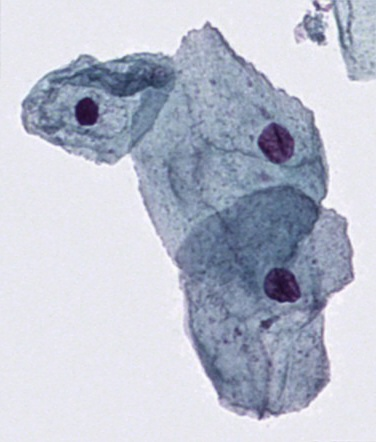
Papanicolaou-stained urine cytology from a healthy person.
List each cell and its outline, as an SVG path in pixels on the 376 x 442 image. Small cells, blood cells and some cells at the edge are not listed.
- d="M162 53H131L112 61H98L86 53L77 56L70 65L46 73L22 103V125L25 131L71 155L93 163H118L149 132L173 90L176 69L172 59Z": superficial squamous epithelial cell
- d="M208 23L184 37L172 59V72L169 77L142 95L132 125L130 155L138 175L140 195L168 253L181 270L259 276L270 269L289 264L296 248L312 231L320 213V202L328 192V161L313 112L296 97L272 85L228 45L215 26Z": superficial squamous epithelial cell
- d="M288 185L264 187L239 198L218 215H212L197 224L173 255L180 269L178 284L184 296V333L215 385L222 407L254 419H267L273 415L300 411L312 403L329 384L332 369L324 343V309L333 295L354 280V249L348 236L346 217L334 209L322 206L302 190Z": superficial squamous epithelial cell
3 superficial squamous cells.